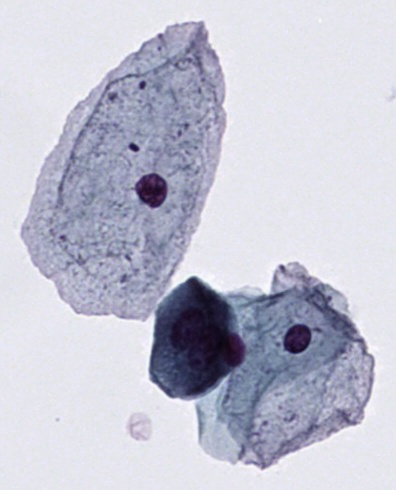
Urine cytology, liquid-based preparation, Papanicolaou stain.
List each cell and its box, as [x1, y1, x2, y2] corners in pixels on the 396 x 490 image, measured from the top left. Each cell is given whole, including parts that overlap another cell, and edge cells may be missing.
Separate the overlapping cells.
3 superficial squamous cells.
Superficial squamous cells: [20, 21, 226, 321]; [148, 277, 245, 401]; [196, 261, 374, 467]